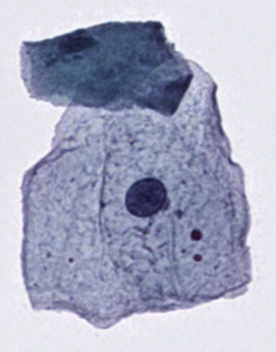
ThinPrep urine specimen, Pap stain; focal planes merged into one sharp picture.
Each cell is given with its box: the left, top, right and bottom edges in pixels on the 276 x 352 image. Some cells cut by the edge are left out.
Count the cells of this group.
Cells identified: 2 superficial squamous cells.
- left=20, top=22, right=192, bottom=116: superficial squamous epithelial cell
- left=22, top=58, right=252, bottom=330: superficial squamous epithelial cell